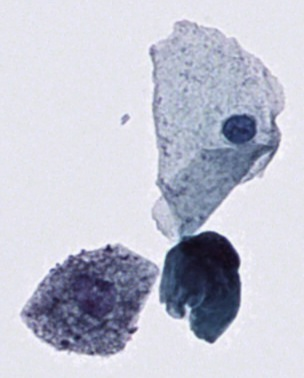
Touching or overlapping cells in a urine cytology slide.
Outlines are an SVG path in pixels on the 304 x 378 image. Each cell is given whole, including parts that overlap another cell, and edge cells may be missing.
- d="M184 19L175 24L173 33L166 41L154 44L150 49V56L154 61L152 116L158 147L156 183L162 195L160 201L168 216L172 237H185L199 230L234 187L264 172L282 139L276 119L284 108L282 86L260 59L244 50L238 41L226 37L218 30L200 27Z": superficial squamous epithelial cell
- d="M274 149L268 146L199 149L192 159L173 174L152 201L151 218L164 239L179 246L185 244L215 214L224 200L249 179L245 178L253 166Z": superficial squamous epithelial cell
- d="M204 231L182 239L169 251L164 260L158 295L172 316L180 319L186 315L192 333L207 343H214L229 327L240 309V256L227 238L216 232Z": superficial squamous epithelial cell
- d="M157 265L120 243H112L92 251H81L68 257L45 276L20 316L34 335L55 349L111 357L125 348L130 337L136 333L138 319L158 279Z": superficial squamous epithelial cell
Cells identified: 4 superficial squamous cells.